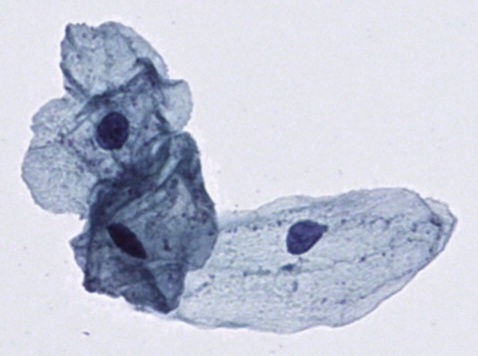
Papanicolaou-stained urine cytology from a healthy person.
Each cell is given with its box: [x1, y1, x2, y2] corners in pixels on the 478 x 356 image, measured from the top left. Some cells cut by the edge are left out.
Superficial squamous cell at [21, 24, 193, 220]
Superficial squamous cell at [71, 132, 219, 316]
Superficial squamous cell at [138, 186, 454, 332]
3 superficial squamous cells.